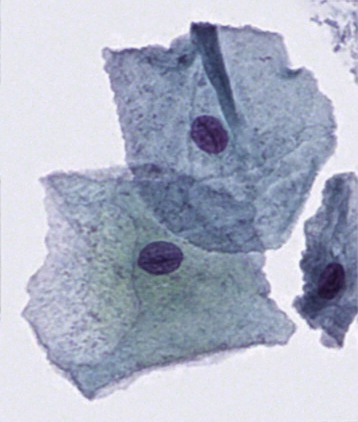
Urine cytology, liquid-based preparation, Papanicolaou stain.
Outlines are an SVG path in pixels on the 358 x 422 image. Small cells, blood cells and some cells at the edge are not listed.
Superficial squamous cell at d="M105 49L103 61L115 96L119 125L125 143V160L140 193L155 215L173 232L214 253H264L282 246L307 204L317 173L337 145V124L332 103L319 91L314 74L303 67H291L282 37L277 33L261 31L249 25L217 27L199 21L192 25L188 35L175 39L167 47L147 45L137 49Z"
Superficial squamous cell at d="M349 171L337 173L326 181L321 205L303 226L305 247L299 258L303 291L295 302V309L307 325L320 333L321 343L329 349L342 348L347 329L353 325L357 315V177Z"
Superficial squamous cell at d="M42 179L49 224L45 239L47 256L41 269L27 283L29 303L23 311V318L30 325L37 343L55 371L72 382L86 398L103 399L115 391L127 388L151 371L179 365L215 363L252 347L283 345L293 337L295 323L271 297V286L265 274V253L269 247L255 226L252 210L245 203L216 185L186 175L166 173L154 167L132 169L113 165L85 171H53Z"
Cells identified: 3 superficial squamous cells.